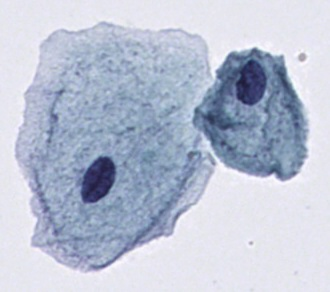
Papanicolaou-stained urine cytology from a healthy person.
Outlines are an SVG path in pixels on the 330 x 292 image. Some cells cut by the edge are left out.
1. Superficial squamous epithelial cell: d="M237 50L231 53L217 70L211 90L195 113V124L211 142L217 158L225 165L252 176H271L286 182L298 173L307 159V111L295 94L282 55L269 54L261 48Z"
2. Superficial squamous epithelial cell: d="M176 28L141 30L103 22L77 32L57 30L41 44L39 68L25 93V111L15 143V156L31 187V209L37 216L31 242L63 265L80 272H98L131 249L171 235L180 215L197 202L217 166L213 154L205 148L203 140L208 122L205 102L213 86V74L209 64L208 47L201 37Z"
2 superficial squamous cells.